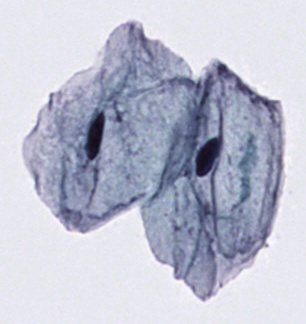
Urine cytology, liquid-based preparation, Papanicolaou stain.
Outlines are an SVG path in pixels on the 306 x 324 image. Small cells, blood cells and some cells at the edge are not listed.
Superficial squamous epithelial cell at d="M135 20L123 23L111 32L99 56V62L95 66L77 73L51 94L39 112L35 128L23 141V161L33 177L35 192L57 220L73 232H91L155 195L189 167L203 138V96L191 68L185 60L166 46L147 37L142 24Z"
Superficial squamous epithelial cell at d="M216 58L203 70L191 104L171 134L162 179L139 208L147 241L155 258L172 269L173 274L183 280L201 300L213 298L222 286L253 264L257 252L271 236L285 186V117L281 102L265 98L254 91L232 69Z"
2 superficial squamous cells.